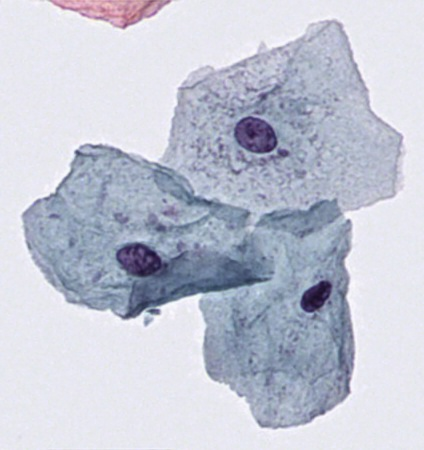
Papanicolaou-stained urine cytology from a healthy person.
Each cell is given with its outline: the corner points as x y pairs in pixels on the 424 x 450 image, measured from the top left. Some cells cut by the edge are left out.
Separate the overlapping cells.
In this view: 3 superficial squamous cells.
Superficial squamous cell at [338 21 329 19 313 23 300 39 281 47 266 47 254 56 246 57 224 69 200 67 178 89 178 102 172 118 168 146 161 163 156 167 158 186 173 203 175 216 180 222 206 215 234 229 248 231 252 225 256 231 301 239 330 224 343 211 362 209 396 195 404 179 404 141 398 130 371 112 368 91 352 57 346 32]
Superficial squamous cell at [22 215 24 239 28 250 49 283 72 304 113 311 124 319 132 319 149 307 196 293 225 291 245 283 264 281 274 271 272 260 250 230 250 224 240 209 200 199 194 195 187 180 169 168 101 143 88 143 78 147 72 159 70 173 63 178 55 192 34 202]
Superficial squamous cell at [330 201 307 211 284 209 264 217 246 235 234 253 214 263 206 291 200 299 200 310 206 320 204 363 207 373 214 381 226 384 246 400 259 426 266 429 306 425 329 412 350 395 356 344 348 303 350 274 346 269 345 259 352 245 352 223 342 216 337 205]